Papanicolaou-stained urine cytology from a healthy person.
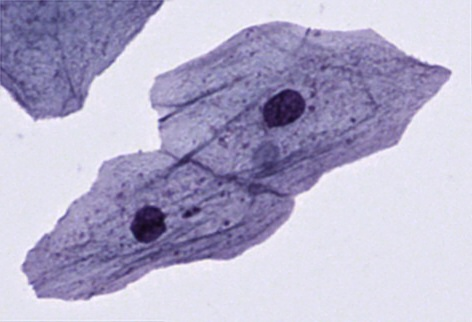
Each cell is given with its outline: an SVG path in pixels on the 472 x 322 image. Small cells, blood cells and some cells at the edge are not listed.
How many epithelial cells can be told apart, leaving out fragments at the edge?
In this view: 2 superficial squamous cells.
Superficial squamous cell at d="M150 104L160 117L158 132L162 149L176 163L189 165L202 172L213 185L238 187L251 195H274L292 199L313 186L333 168L350 164L395 145L416 111L449 79L450 71L445 67L422 63L406 55L372 29L323 31L304 29L300 25L284 21H273L249 27L210 53L159 75L151 87Z"
Superficial squamous cell at d="M294 201L255 177L215 173L195 157L180 159L162 149L121 155L102 164L91 189L78 197L53 230L30 249L22 265V272L41 299L85 301L90 297L118 292L152 269L202 259H234L267 240L294 213Z"